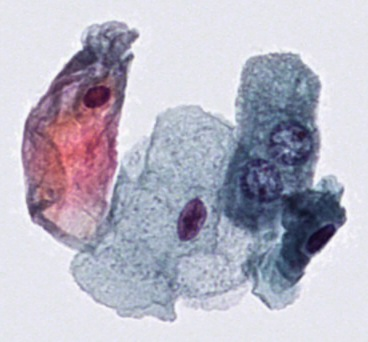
Touching or overlapping cells in a urine cytology slide.
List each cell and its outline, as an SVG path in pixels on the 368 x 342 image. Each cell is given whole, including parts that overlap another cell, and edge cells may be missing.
Superficial squamous cell at d="M122 21L90 25L82 31L81 49L55 76L39 102L28 113L24 123L22 168L26 187V209L32 221L74 251H90L110 235L108 196L120 160L118 130L124 91L132 65V46L138 36L134 28Z"
Superficial squamous cell at d="M295 53L283 51L256 55L245 63L234 104V150L226 181L218 197V205L230 221L252 235H265L283 225L289 210L311 190L322 142L318 127V103L322 86L316 73Z"
Superficial squamous cell at d="M199 106L178 105L167 109L158 116L150 137L134 145L124 155L112 193L110 212L89 244L72 259L70 273L79 287L98 303L114 309L120 317H156L172 323L176 318L175 305L177 301L188 309L199 311L231 309L244 299L252 287L260 253L279 234L287 193L274 175L255 168L232 123L221 116L206 113Z"
Superficial squamous cell at d="M334 175L323 177L314 188L286 193L282 198V223L285 229L281 242L272 246L266 254L252 257L243 263V271L249 279L252 293L259 296L271 310H283L302 294V281L313 260L347 224L348 210L341 206L345 187L338 185Z"
In this view: 4 superficial squamous cells.